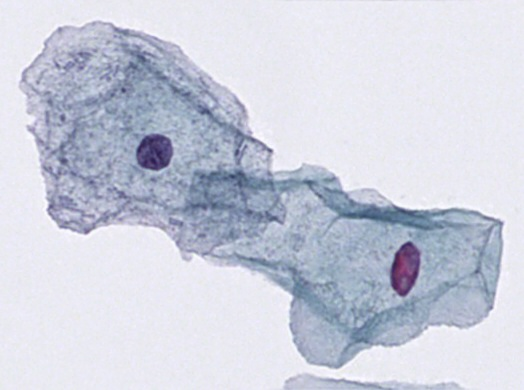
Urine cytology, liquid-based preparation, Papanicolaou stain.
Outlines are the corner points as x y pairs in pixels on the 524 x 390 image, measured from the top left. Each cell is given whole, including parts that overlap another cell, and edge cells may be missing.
1. Superficial squamous cell: [23 71 20 87 26 95 26 112 30 116 28 126 40 152 42 177 48 197 48 215 62 228 86 233 102 225 160 227 178 243 184 254 206 257 222 247 253 235 279 218 280 182 279 175 274 175 272 172 272 151 262 141 251 136 248 114 243 104 226 87 198 69 175 44 130 29 114 27 104 21 90 22 82 27 64 25 51 34 42 53]
2. Superficial squamous cell: [192 197 190 220 202 238 216 245 208 258 211 263 244 266 260 273 293 295 290 304 290 331 296 349 310 364 338 369 364 349 375 345 398 347 414 340 431 325 448 325 462 329 478 325 494 307 502 259 502 223 494 217 472 209 401 209 372 189 344 190 334 174 315 165 304 165 292 173 280 173 269 179 254 177 242 171 216 173 206 177]
In this view: 2 superficial squamous cells.